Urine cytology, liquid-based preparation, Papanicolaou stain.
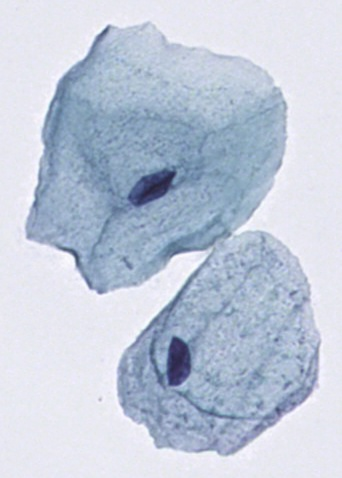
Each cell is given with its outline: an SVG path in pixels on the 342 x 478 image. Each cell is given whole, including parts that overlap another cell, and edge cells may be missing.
Superficial squamous epithelial cell at d="M261 67L241 57L217 55L205 49L169 43L151 23L134 27L109 25L103 29L90 47L87 57L61 77L49 105L41 131L45 149L39 165L33 207L25 223L27 237L35 243H45L73 254L78 269L92 290L108 293L113 289L142 284L177 253L207 251L233 234L251 217L272 188L285 151L287 105L282 92Z"
Superficial squamous epithelial cell at d="M274 236L263 231H247L215 243L175 299L121 355L117 369L119 404L128 417L150 430L157 447L190 453L215 451L222 457H229L259 437L289 411L300 406L314 391L319 381L321 337L311 309V287L301 263Z"
2 superficial squamous cells.